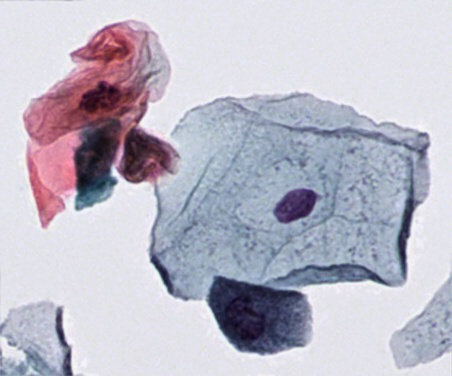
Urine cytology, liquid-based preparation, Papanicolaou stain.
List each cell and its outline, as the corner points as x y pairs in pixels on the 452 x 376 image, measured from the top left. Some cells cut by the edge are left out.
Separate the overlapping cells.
3 superficial squamous cells.
1. Superficial squamous cell: [151 25 142 19 117 23 100 30 81 44 69 58 63 75 23 109 22 129 27 136 41 144 76 139 101 126 120 123 165 101 171 88 172 73 160 39]
2. Superficial squamous cell: [430 139 423 132 401 128 396 124 374 124 344 104 326 102 306 92 277 96 257 94 248 98 227 96 189 110 175 128 172 140 177 148 170 147 161 162 161 173 154 188 156 218 148 248 150 262 171 295 182 300 204 300 218 284 224 282 243 282 268 288 306 288 316 284 369 280 394 288 404 286 408 278 406 247 412 230 412 218 418 204 426 198 430 183 426 156]
3. Superficial squamous cell: [208 290 208 306 212 308 220 330 237 350 251 354 279 354 284 350 307 346 312 338 311 306 300 291 256 286 234 280 217 280]